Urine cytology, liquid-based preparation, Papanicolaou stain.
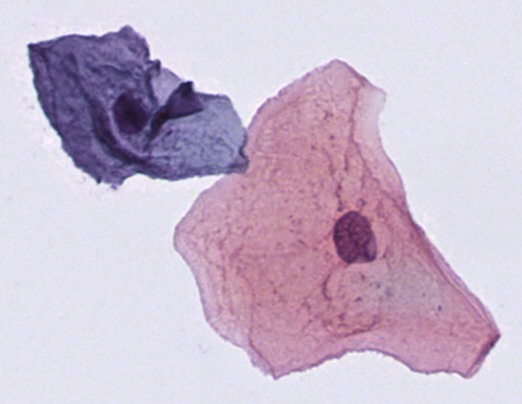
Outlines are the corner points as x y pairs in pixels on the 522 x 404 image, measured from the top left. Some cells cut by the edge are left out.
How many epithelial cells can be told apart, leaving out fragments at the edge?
In this view: 2 superficial squamous cells.
Superficial squamous epithelial cell at [30 44 29 64 39 104 49 124 61 136 63 150 71 156 77 167 95 179 119 186 132 174 144 174 156 180 183 180 193 176 227 174 244 166 247 132 231 100 223 94 199 92 194 85 154 60 143 36 130 26 123 26 102 36 69 34]
Superficial squamous epithelial cell at [291 82 262 104 245 131 241 148 225 176 201 192 175 227 173 246 191 268 199 289 203 316 223 340 243 349 251 364 271 378 309 370 350 352 377 352 405 364 418 374 448 372 461 378 473 378 477 376 484 360 500 338 501 330 483 302 454 273 409 212 397 168 386 156 377 129 377 118 385 106 386 94 347 62 333 60]